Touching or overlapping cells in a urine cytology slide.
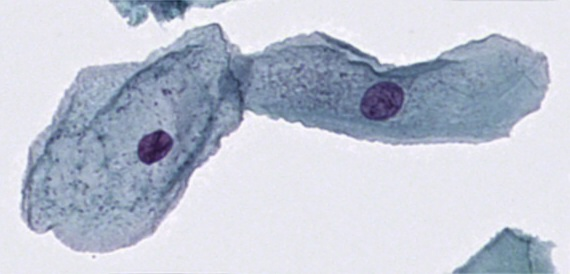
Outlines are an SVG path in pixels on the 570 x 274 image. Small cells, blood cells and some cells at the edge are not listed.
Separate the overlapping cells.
Cells identified: 2 superficial squamous cells.
Superficial squamous epithelial cell at d="M219 93L223 99L257 115L298 123L312 129H325L364 141L393 145L445 141L481 143L509 137L513 125L540 106L551 77L549 62L545 55L496 33L450 49L434 61L398 67L385 65L327 33L313 31L278 41L261 53H239L229 63L219 83Z"
Superficial squamous epithelial cell at d="M220 25L210 23L195 27L169 47L154 50L141 63L131 61L95 65L79 72L60 101L51 125L38 134L29 148L21 190V217L31 231L51 233L68 248L83 253H112L154 234L162 220L181 200L196 168L218 152L224 136L233 133L243 119L245 87L251 67L249 59L229 41Z"